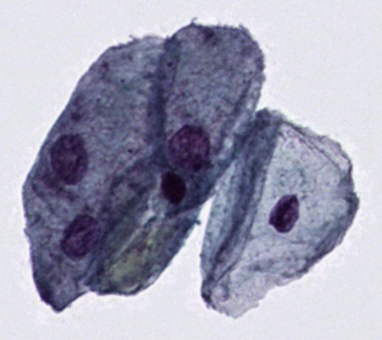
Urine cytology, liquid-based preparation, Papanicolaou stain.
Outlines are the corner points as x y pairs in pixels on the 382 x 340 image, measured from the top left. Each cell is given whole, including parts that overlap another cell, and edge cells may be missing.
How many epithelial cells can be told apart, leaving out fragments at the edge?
In this view: 4 superficial squamous cells.
Superficial squamous cell at [244 25 202 27 189 23 176 31 166 44 153 87 146 124 147 136 162 174 162 184 154 194 153 207 164 219 201 210 242 163 266 85 263 50 251 30]
Superficial squamous cell at [155 34 111 47 101 54 75 88 69 104 44 140 34 166 25 179 23 209 25 232 31 244 33 280 41 300 53 311 65 310 72 301 93 288 147 212 157 169 155 141 165 111 171 77 171 63 165 50 165 42]
Superficial squamous cell at [232 152 227 162 215 162 199 157 189 150 175 150 158 143 147 156 113 178 107 185 103 199 103 234 87 276 87 284 91 290 99 294 132 296 151 286 174 261 199 222 199 211 233 161]
Superficial squamous cell at [273 108 263 108 254 113 236 138 231 165 219 179 213 194 201 246 201 298 208 307 231 318 238 318 258 305 269 290 290 284 304 276 319 260 335 250 359 209 359 198 353 186 353 163 343 148 326 136 289 122]